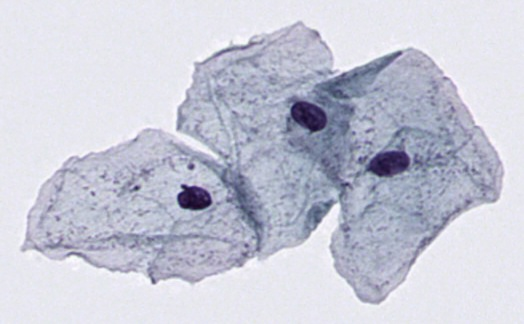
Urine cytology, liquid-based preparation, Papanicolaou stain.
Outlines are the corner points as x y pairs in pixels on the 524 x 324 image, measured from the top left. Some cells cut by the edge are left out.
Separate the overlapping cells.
Cells identified: 3 superficial squamous cells.
Superficial squamous epithelial cell at [301 22 290 24 281 30 253 36 244 45 219 50 196 65 192 72 192 83 176 114 178 130 198 140 223 161 226 186 237 202 241 215 258 239 258 255 264 258 282 248 292 248 303 243 338 200 350 166 354 145 352 100 370 77 369 64 358 68 361 74 356 80 347 79 343 75 334 76 334 56 317 31]
Superficial squamous epithelial cell at [414 48 380 57 338 75 316 91 316 98 330 119 329 130 316 145 316 157 322 169 336 184 340 200 340 223 330 239 330 251 339 275 349 283 357 297 367 304 382 302 397 289 422 251 454 219 476 206 496 201 502 192 504 168 497 152 483 130 474 124 474 118 458 95 454 82 424 52]
Superficial squamous epithelial cell at [268 214 254 186 238 169 180 142 163 130 148 128 130 141 112 149 76 156 66 161 58 172 48 178 28 213 24 249 42 252 53 260 80 256 97 268 113 272 144 272 153 282 181 278 196 284 208 276 244 266 260 256 268 231]